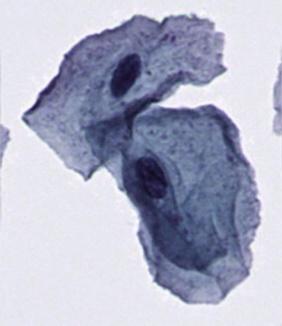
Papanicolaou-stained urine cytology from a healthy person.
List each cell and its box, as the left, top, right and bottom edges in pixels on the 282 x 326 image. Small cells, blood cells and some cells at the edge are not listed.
1. Superficial squamous epithelial cell: left=22, top=15, right=225, bottom=179
2. Superficial squamous epithelial cell: left=90, top=105, right=261, bottom=305
In this view: 2 superficial squamous cells.